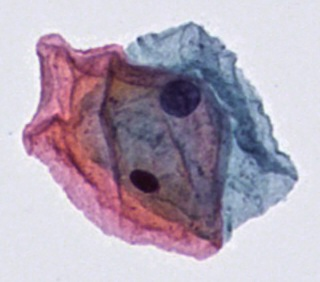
Papanicolaou-stained urine cytology from a healthy person.
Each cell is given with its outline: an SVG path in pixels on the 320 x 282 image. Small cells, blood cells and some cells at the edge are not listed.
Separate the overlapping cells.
Cells identified: 2 superficial squamous cells.
1. Superficial squamous cell: d="M190 22L160 34L142 35L126 48L118 50L101 83L77 103L78 118L75 129L85 157L101 165L119 186L160 218L178 222L198 237L205 238L213 248L225 249L243 225L269 215L275 206L293 192L298 181L297 164L289 154L280 150V142L274 134V124L263 110L261 96L244 71L236 66L240 55L228 50L221 38L210 36L202 25Z"
2. Superficial squamous cell: d="M42 35L36 43V54L40 60V101L22 131L24 151L45 165L71 202L102 233L134 245H146L199 261H206L216 255L232 232L222 212V195L228 157L232 151V135L223 111L209 90L190 77L133 61L115 43L90 49H74L59 33Z"